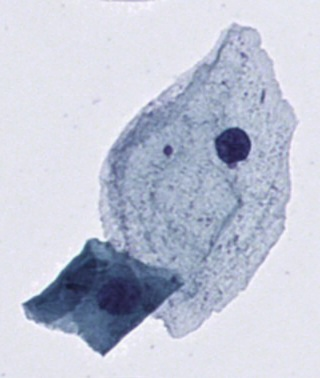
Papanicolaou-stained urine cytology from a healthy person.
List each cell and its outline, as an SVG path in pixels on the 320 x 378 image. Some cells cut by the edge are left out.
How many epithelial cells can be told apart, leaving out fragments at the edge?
Cells identified: 2 superficial squamous cells.
- d="M238 23L230 25L220 35L214 49L203 60L180 75L128 123L104 159L99 173L98 212L104 235L115 249L123 269L143 288L172 337L188 335L200 327L210 313L226 307L248 285L286 226V207L290 201V141L298 118L281 93L272 59L262 49L259 33Z": superficial squamous epithelial cell
- d="M90 239L80 255L68 263L54 279V283L40 295L27 300L22 309L24 315L35 323L79 336L96 353L106 355L164 303L176 287V278L170 272L146 266L120 253L101 239Z": superficial squamous epithelial cell